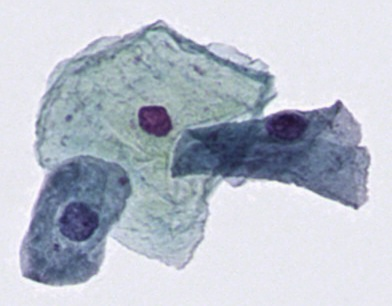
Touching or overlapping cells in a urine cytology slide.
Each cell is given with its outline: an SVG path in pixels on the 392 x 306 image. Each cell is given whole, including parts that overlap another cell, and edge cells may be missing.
- d="M156 21L122 37L100 38L78 54L57 64L48 79L46 93L38 107L34 155L40 165L62 187L98 211L108 231L118 242L138 254L156 259L169 267L182 269L189 264L206 233L212 193L222 178L238 169L248 150L256 121L268 103L276 97V81L260 59H254L225 43L201 45L185 38L169 24Z": superficial squamous epithelial cell
- d="M368 201L370 153L362 144L360 124L348 107L339 101L322 109H281L254 121L216 125L192 131L184 137L174 157L176 165H182L193 158L201 159L236 187L245 181H277L309 189L353 209L364 207Z": superficial squamous epithelial cell
- d="M126 169L117 163L83 155L66 160L51 170L36 199L32 221L20 249V265L26 277L44 285L60 287L78 285L98 271L104 261L108 233L122 216L132 193V182Z": superficial squamous epithelial cell
Cells identified: 3 superficial squamous cells.